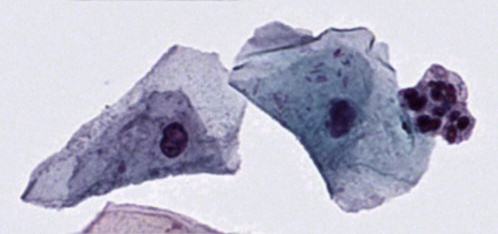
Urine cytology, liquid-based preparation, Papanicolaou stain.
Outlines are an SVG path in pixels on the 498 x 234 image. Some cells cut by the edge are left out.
1. Superficial squamous epithelial cell: d="M237 63L227 77L230 85L237 93L271 115L296 136L311 155L332 199L343 210L356 213L381 206L414 188L426 171L433 146L432 136L439 129L438 120L426 118L417 125L409 118V113H425L429 107L426 93L420 87L400 89L397 73L389 61L388 47L375 40L369 30L363 27L328 29L318 37H311L292 47L254 55Z"
2. Superficial squamous epithelial cell: d="M245 96L230 79L218 54L175 45L121 101L107 107L101 115L79 128L61 151L34 168L23 199L31 205L47 209H65L87 197L104 195L125 185L171 175H233L241 165L239 131L247 110Z"
2 superficial squamous cells.